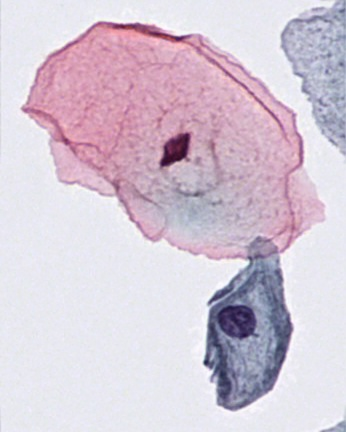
Touching or overlapping cells in a urine cytology slide.
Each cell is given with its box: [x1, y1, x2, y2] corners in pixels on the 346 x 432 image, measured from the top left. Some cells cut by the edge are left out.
Superficial squamous cells: [23, 22, 325, 260]; [203, 238, 295, 410]
In this view: 2 superficial squamous cells.